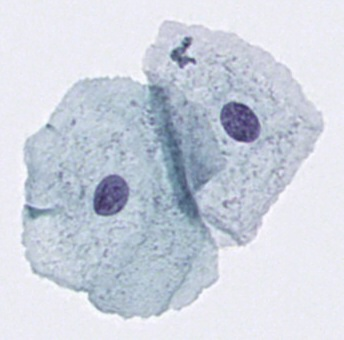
Urine cytology, liquid-based preparation, Papanicolaou stain.
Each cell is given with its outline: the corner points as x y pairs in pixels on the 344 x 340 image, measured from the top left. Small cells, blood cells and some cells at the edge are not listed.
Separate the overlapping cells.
Cells identified: 2 superficial squamous cells.
- [169 20 161 26 156 40 146 50 142 67 148 84 148 112 161 142 164 162 174 192 184 212 207 227 219 245 246 246 259 232 269 207 290 184 300 164 312 152 324 129 324 118 307 100 289 69 277 63 266 50 250 46 230 32 214 32 198 25]: superficial squamous cell
- [80 80 70 88 46 126 24 143 26 204 22 211 22 244 28 264 42 278 48 278 70 290 86 293 99 311 123 318 151 318 170 308 180 309 192 303 201 291 218 280 218 244 204 224 196 202 198 190 217 173 222 162 218 146 193 129 189 110 166 88 144 86 124 76]: superficial squamous cell